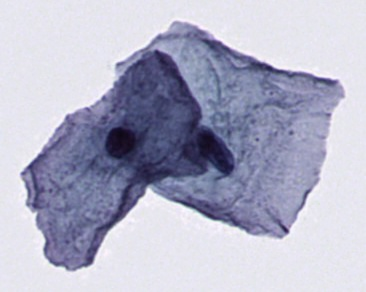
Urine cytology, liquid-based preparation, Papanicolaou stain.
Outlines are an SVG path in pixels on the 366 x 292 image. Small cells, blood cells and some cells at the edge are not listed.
1. Superficial squamous cell: d="M173 22L149 46L121 63L117 69L113 93L124 126L137 140L135 172L138 179L153 192L177 204L193 208L207 218L236 226L255 236L285 238L310 191L321 178V167L327 154L331 112L343 100L344 88L337 80L273 68L261 60L225 46L203 28L189 22Z"
2. Superficial squamous cell: d="M158 48L149 46L116 68L117 81L112 89L95 105L68 115L53 132L36 159L21 174L27 189L25 204L35 213L37 227L45 237L43 252L52 264L66 270H82L91 265L105 235L136 205L146 187L162 178L185 175L199 167L205 158L207 136L203 129V112L200 104L179 72L176 61Z"
In this view: 2 superficial squamous cells.